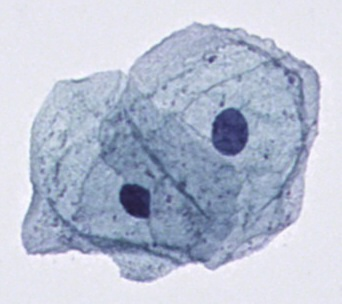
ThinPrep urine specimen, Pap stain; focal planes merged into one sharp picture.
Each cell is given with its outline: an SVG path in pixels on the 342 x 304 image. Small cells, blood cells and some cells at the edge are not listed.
- d="M190 24L167 36L132 65L114 108L101 125L99 140L103 160L121 176L124 197L131 208L148 219L155 244L215 270L260 251L299 218L305 195V172L309 152L319 130L317 119L321 82L313 66L279 50L271 38L249 34L242 28Z": superficial squamous epithelial cell
- d="M62 80L54 86L31 128L33 198L21 229L23 248L31 254H59L67 250L105 254L114 260L126 279L135 282H153L189 262L205 263L233 226L239 183L229 160L196 135L181 118L159 110L132 85L124 73L118 70L99 72L79 80Z": superficial squamous epithelial cell
Cells identified: 2 superficial squamous cells.